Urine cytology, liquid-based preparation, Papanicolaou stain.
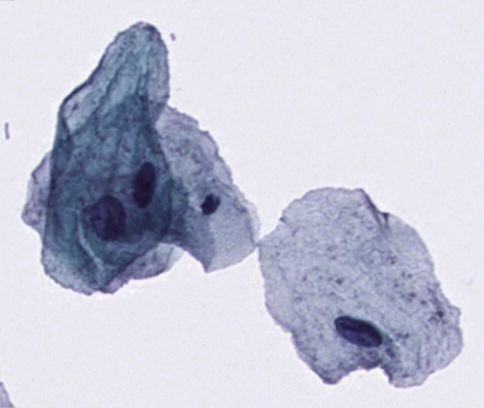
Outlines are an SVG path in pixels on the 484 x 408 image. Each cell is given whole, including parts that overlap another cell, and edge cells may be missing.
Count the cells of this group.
In this view: 3 superficial squamous cells.
1. Superficial squamous cell: d="M144 22H138L117 35L92 75L61 103L56 142L51 152L32 172L28 182L27 200L22 208V220L40 232V258L45 272L64 288L82 294L115 293L133 278L132 269L136 262L163 244L182 248L190 237V197L169 166L156 128L160 116L168 108L170 96L168 52L156 28Z"
2. Superficial squamous cell: d="M57 139L51 178L52 196L57 211L44 225L42 245L53 268L65 279L75 283L114 288L138 278H155L161 273L163 275L181 251L191 255L206 274H215L232 268L241 261H247L267 241L269 219L255 206L245 188L237 181L226 157L209 134L190 117L164 102L153 99L120 100L63 132Z"
3. Superficial squamous cell: d="M314 188L285 208L275 228L258 246L266 310L274 322L290 334L299 356L324 382L336 384L356 370L381 368L393 387L413 388L432 372L451 363L461 352L464 338L460 329V312L445 298L428 249L417 232L406 222L386 212H380L363 190Z"